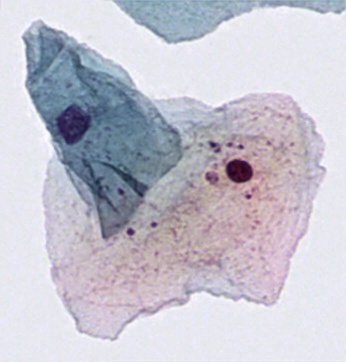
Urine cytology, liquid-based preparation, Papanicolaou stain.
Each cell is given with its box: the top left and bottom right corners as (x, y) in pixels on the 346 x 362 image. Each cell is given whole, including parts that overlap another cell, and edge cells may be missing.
Superficial squamous epithelial cell at (23, 21), (183, 227)
Superficial squamous epithelial cell at (43, 93), (327, 341)
In this view: 2 superficial squamous cells.